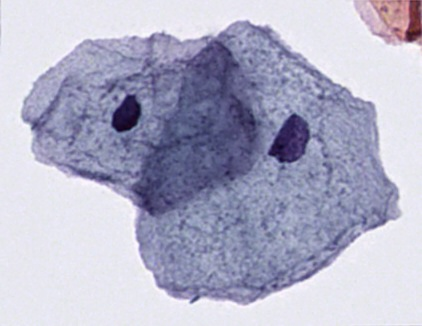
Papanicolaou-stained urine cytology from a healthy person.
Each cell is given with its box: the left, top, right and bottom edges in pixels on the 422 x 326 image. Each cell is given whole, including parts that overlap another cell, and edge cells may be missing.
Superficial squamous cells: left=21, top=33, right=269, bottom=213; left=131, top=21, right=401, bottom=305
2 superficial squamous cells.